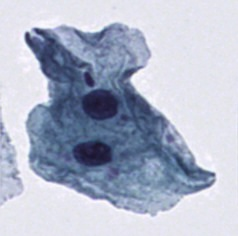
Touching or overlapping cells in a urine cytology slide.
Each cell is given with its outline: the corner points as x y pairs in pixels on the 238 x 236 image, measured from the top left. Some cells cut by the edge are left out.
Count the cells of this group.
In this view: 2 superficial squamous cells.
- [27 30 25 36 29 52 47 80 50 115 63 135 142 156 160 156 174 162 195 161 185 133 151 100 131 89 134 72 150 63 153 55 151 44 141 28 130 22 117 22 108 29 93 34 64 26]: superficial squamous epithelial cell
- [25 133 29 142 27 170 53 185 79 192 97 203 113 205 123 210 139 210 147 215 157 216 194 197 211 183 206 174 188 166 182 155 167 144 167 124 159 108 131 99 113 88 94 87 40 105 32 110]: superficial squamous epithelial cell